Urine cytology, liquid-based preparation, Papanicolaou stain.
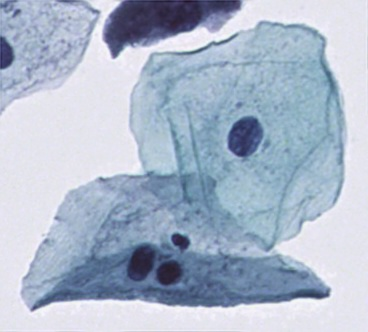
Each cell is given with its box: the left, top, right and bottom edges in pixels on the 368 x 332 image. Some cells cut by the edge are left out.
Superficial squamous epithelial cell at left=130, top=22, right=346, bottom=254
Superficial squamous epithelial cell at left=21, top=172, right=330, bottom=310
2 superficial squamous cells.